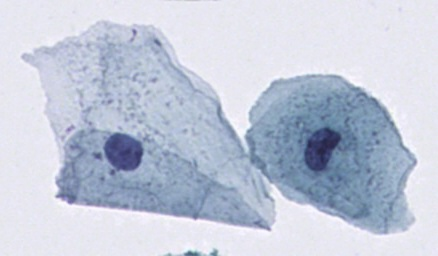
ThinPrep urine specimen, Pap stain; focal planes merged into one sharp picture.
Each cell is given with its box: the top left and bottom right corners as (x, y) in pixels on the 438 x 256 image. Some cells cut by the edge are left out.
Superficial squamous epithelial cell at (25, 21), (275, 230)
Superficial squamous epithelial cell at (245, 74), (417, 236)
Cells identified: 2 superficial squamous cells.